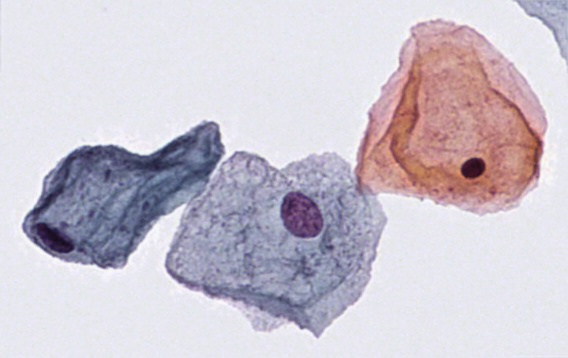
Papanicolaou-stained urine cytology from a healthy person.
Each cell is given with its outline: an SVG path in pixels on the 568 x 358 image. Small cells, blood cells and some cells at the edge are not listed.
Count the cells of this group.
Cells identified: 3 superficial squamous cells.
- d="M414 25L410 36L400 47L397 70L380 91L376 103L368 109L366 129L356 153L354 181L365 195H406L416 199H428L476 215L512 210L536 186L540 177L544 135L548 129V119L540 101L520 71L474 29L457 25L448 19H432Z": superficial squamous epithelial cell
- d="M219 126L213 121L199 123L152 155H135L116 145L78 147L66 155L43 179L39 201L22 221L23 232L42 251L66 263L122 269L160 217L172 213L203 192L210 175L224 155Z": superficial squamous epithelial cell
- d="M234 153L221 162L205 188L183 209L178 229L166 255V273L183 287L230 302L243 312L250 325L260 333L274 331L285 323H292L319 337L341 312L359 299L370 283L376 247L386 226L384 209L374 190L356 177L344 158L332 151L314 153L280 169L248 151Z": superficial squamous epithelial cell